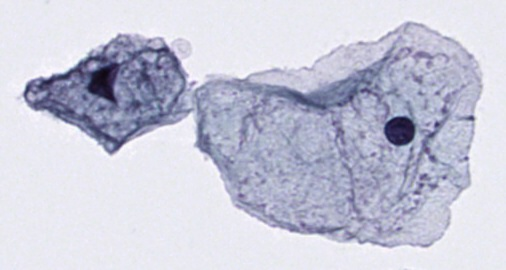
Urine cytology, liquid-based preparation, Papanicolaou stain.
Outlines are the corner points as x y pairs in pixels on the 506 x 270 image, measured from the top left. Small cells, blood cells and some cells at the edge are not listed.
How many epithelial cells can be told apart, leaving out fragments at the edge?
Cells identified: 2 superficial squamous cells.
- [163 38 141 37 135 33 119 34 107 45 95 48 75 69 61 75 31 80 25 86 23 99 31 109 44 111 79 127 83 133 99 142 106 152 115 153 120 146 162 125 183 120 194 108 195 95 189 77 179 62 180 55 175 45 167 46]: superficial squamous cell
- [479 63 454 39 439 34 425 24 409 21 377 41 337 47 322 56 309 69 270 69 252 73 244 79 211 75 195 91 197 147 211 157 219 168 232 204 271 227 294 233 323 235 340 243 375 243 381 247 429 247 446 232 451 223 451 203 471 184 469 149 475 132 475 105 483 91 483 74]: superficial squamous cell